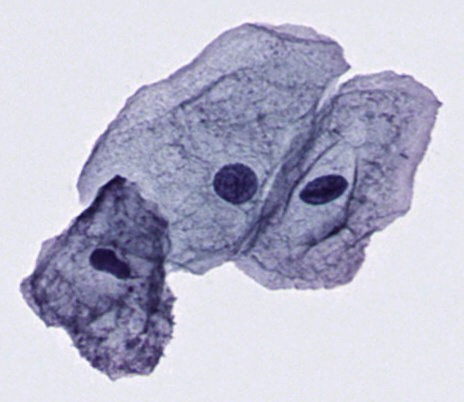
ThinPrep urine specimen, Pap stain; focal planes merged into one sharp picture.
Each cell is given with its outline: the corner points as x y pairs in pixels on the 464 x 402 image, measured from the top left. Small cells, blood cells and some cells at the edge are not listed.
- [341 46 306 25 246 23 218 35 192 63 164 81 145 86 129 98 117 118 99 137 80 173 79 199 85 206 105 216 112 243 129 255 159 261 174 271 186 271 195 275 203 275 218 265 236 260 254 248 279 224 293 195 311 171 317 155 328 140 326 109 336 91 338 77 348 69]: superficial squamous epithelial cell
- [414 77 380 71 350 77 335 88 291 144 246 239 232 258 241 272 270 291 319 291 351 282 366 258 370 237 404 215 412 205 414 175 427 151 432 128 440 111 437 96]: superficial squamous epithelial cell
- [112 179 98 191 89 208 77 216 64 232 42 244 36 269 20 283 20 292 30 309 51 327 63 327 69 332 74 345 92 367 110 379 123 379 132 375 150 374 158 365 174 335 176 296 166 283 166 219 135 184 124 179]: superficial squamous epithelial cell
3 superficial squamous cells.